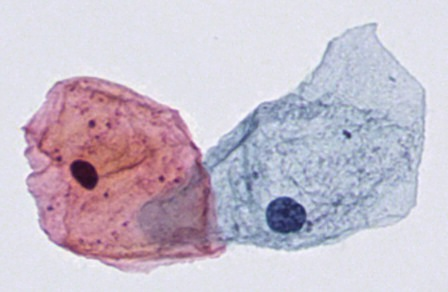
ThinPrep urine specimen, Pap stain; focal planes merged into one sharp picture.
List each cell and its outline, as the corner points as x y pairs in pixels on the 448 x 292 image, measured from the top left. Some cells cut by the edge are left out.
- [426 92 380 44 377 25 370 22 351 28 328 44 321 62 299 87 278 100 264 102 207 151 201 165 144 208 140 219 152 236 170 242 203 242 218 236 228 244 258 246 281 252 299 252 316 246 336 244 362 230 386 228 396 224 409 215 418 199 418 167 424 152]: superficial squamous cell
- [49 89 41 108 24 127 28 138 24 155 32 170 26 179 26 187 36 200 38 224 48 238 76 256 98 260 124 272 143 274 165 264 216 257 226 250 226 242 218 223 218 202 210 174 202 163 202 152 194 142 189 127 177 111 132 88 94 76 64 79]: superficial squamous cell
2 superficial squamous cells.